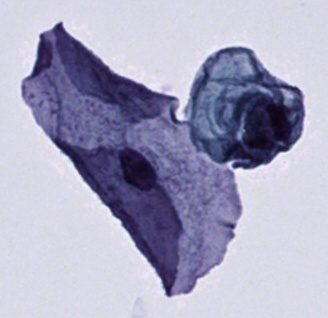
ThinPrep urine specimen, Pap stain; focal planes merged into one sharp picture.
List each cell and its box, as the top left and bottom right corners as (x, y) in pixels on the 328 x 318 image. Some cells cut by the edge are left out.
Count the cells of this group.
Cells identified: 2 superficial squamous cells.
Superficial squamous epithelial cell at (184, 47), (304, 169)
Superficial squamous epithelial cell at (22, 25), (242, 297)